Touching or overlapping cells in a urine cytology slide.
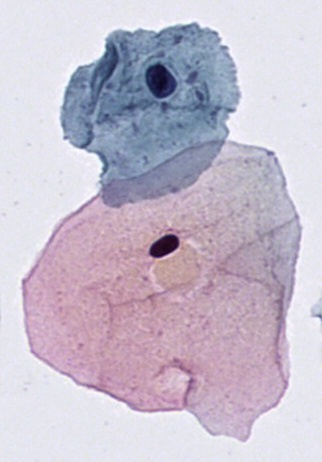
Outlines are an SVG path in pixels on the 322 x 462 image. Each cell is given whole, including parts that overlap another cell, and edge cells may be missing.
1. Superficial squamous epithelial cell: d="M216 31L206 29L198 23L174 25L159 33L147 29H117L108 35L105 53L96 62L79 67L72 76L61 109L63 133L71 144L93 152L101 159V197L107 205L122 207L127 203L147 201L182 191L193 184L217 157L221 145L227 140V118L240 103L241 93L237 85L235 61Z"
2. Superficial squamous epithelial cell: d="M206 137L142 173L104 180L98 196L88 199L57 223L47 245L21 282L23 321L31 353L79 386L100 391L141 413L191 411L211 435H227L247 441L255 419L280 402L289 383L291 368L285 315L293 295L295 264L301 243V222L287 192L283 170L275 153L262 147L235 143L226 137Z"
2 superficial squamous cells.